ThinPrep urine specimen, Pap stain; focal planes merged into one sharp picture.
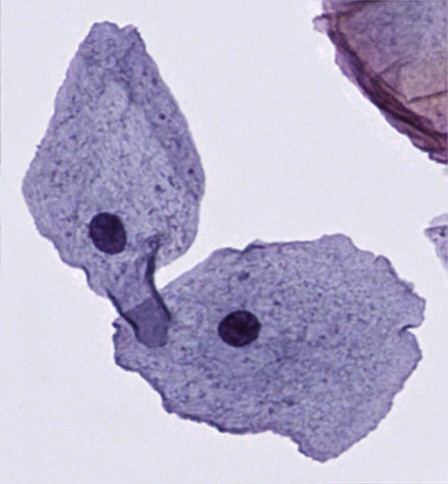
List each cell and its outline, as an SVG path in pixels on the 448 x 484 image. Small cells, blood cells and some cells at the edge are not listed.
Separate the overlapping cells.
In this view: 2 superficial squamous cells.
1. Superficial squamous epithelial cell: d="M101 22L91 28L72 58L68 74L54 100V115L48 124V130L24 176L22 195L39 232L55 245L65 263L84 272L92 291L114 304L127 322L161 328L167 322L168 314L154 284V272L161 266L180 258L193 244L198 232L200 203L206 187L204 170L184 116L162 82L154 60L148 56L138 30L133 26Z"
2. Superficial squamous epithelial cell: d="M426 302L413 285L396 274L389 259L356 248L348 236L327 234L309 242L258 240L242 250L221 248L114 320V359L120 368L138 373L158 390L166 412L186 420L210 424L220 432L244 436L257 432H276L290 438L304 455L313 460L328 462L378 426L389 412L395 395L402 390L408 376L420 364L422 354L412 330L424 322Z"